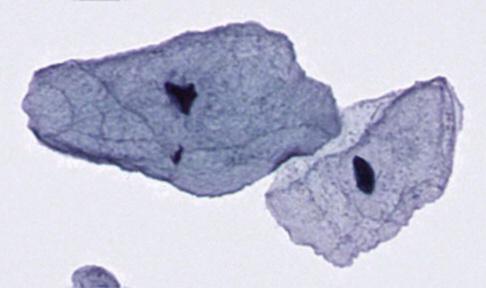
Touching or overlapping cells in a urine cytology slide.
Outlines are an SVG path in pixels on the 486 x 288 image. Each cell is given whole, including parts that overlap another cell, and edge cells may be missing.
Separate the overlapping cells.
In this view: 2 superficial squamous cells.
- d="M341 112L331 89L319 80L309 78L295 58L290 39L281 32L267 30L257 22H235L209 30H191L155 46L93 60H71L47 66L36 71L31 79L28 94L21 104L24 113L29 116L30 130L37 140L49 149L94 164H113L129 172H141L149 178L167 180L184 192L196 196H224L270 174L290 158L315 153L338 134L341 128Z": superficial squamous epithelial cell
- d="M447 78L438 76L401 91L389 92L381 98L355 102L343 110H337L327 120L306 124L294 133L291 150L273 175L271 185L265 193V204L295 244L308 246L333 266L347 268L359 254L392 239L410 220L415 210L442 196L450 181L455 144L463 124V107Z": superficial squamous epithelial cell